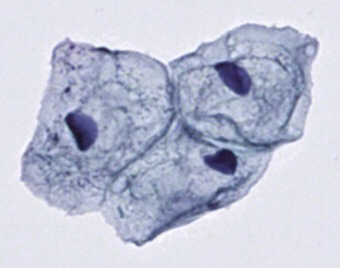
Papanicolaou-stained urine cytology from a healthy person.
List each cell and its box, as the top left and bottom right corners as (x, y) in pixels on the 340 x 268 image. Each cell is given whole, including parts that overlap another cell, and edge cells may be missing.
Superficial squamous cell at (166, 24), (318, 150)
Superficial squamous cell at (20, 40), (178, 216)
Superficial squamous cell at (100, 110), (274, 246)
3 superficial squamous cells.